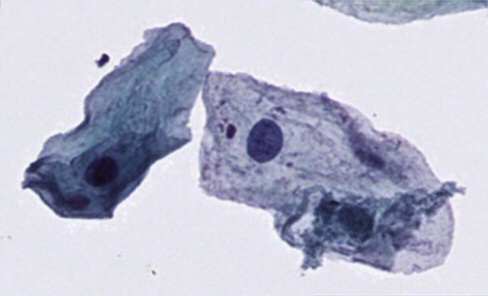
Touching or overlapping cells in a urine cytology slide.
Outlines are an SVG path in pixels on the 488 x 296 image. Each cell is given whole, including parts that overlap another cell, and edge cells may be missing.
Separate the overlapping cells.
In this view: 3 superficial squamous cells.
Superficial squamous epithelial cell at d="M186 25L178 23L147 30L142 44L89 93L84 102V121L72 131L52 136L45 141L41 154L25 171L22 184L58 216L99 220L110 218L121 201L139 186L155 161L192 140L188 122L192 106L213 60L214 48L195 39Z"
Superficial squamous epithelial cell at d="M205 76L202 97L205 106V126L198 178L205 198L218 202L241 203L270 212L283 242L292 250L313 258L351 263L400 276H410L435 268L444 260L453 226L452 205L445 187L431 172L422 151L411 140L391 131L376 130L362 113L346 104L335 102L325 94L293 91L285 86L256 81L241 71L217 74L212 72Z"
Superficial squamous epithelial cell at d="M467 192L466 188L448 182L427 195L425 190L410 194L402 193L393 198L360 196L336 201L323 188H311L303 199L281 208L273 219V228L278 238L301 253L302 272L306 269L312 272L322 265L323 256L328 252H339L348 261L388 271L395 267V255L406 250L411 235L419 231L422 224L433 219L440 207L452 201L454 195L463 197Z"